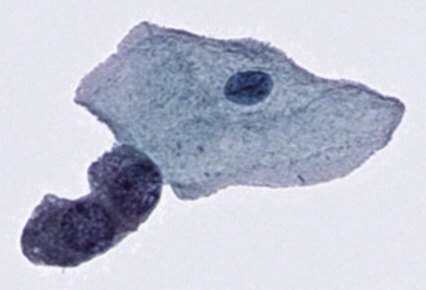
Urine cytology, liquid-based preparation, Papanicolaou stain.
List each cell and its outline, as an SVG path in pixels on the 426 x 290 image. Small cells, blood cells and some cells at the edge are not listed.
- d="M73 97L77 105L85 107L106 124L121 145L141 151L155 173L173 189L178 198L186 201L213 195L231 185L302 187L339 179L385 146L405 113V105L394 97H387L354 81L319 78L294 64L283 51L263 41L249 37L208 39L147 21L135 25L123 37L111 57L85 76Z": superficial squamous epithelial cell
- d="M119 143L106 148L87 163L86 179L112 231L118 235H129L139 229L153 212L163 192L165 180L161 165L149 152L128 143Z": superficial squamous epithelial cell
- d="M137 217L126 202L107 193H91L76 199L45 195L39 200L20 237L23 263L58 267L97 262L126 239L134 228Z": superficial squamous epithelial cell
3 superficial squamous cells.